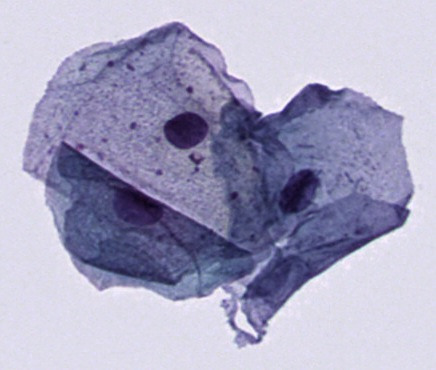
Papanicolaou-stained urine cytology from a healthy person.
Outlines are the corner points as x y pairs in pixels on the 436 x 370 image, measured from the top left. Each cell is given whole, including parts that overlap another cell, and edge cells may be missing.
1. Superficial squamous epithelial cell: [72 54 52 76 35 105 21 152 22 167 61 196 98 214 119 230 142 234 151 241 232 257 253 254 293 233 300 221 316 210 311 202 300 200 295 181 295 164 271 124 257 111 252 89 229 75 225 55 218 47 204 42 186 21 172 22 116 44 93 43]
2. Superficial squamous epithelial cell: [402 116 384 110 374 101 351 89 332 92 320 84 306 85 285 108 277 111 276 116 269 120 264 120 260 111 241 99 232 98 221 110 222 122 212 134 214 173 223 184 232 223 231 237 221 261 223 283 230 296 230 301 224 303 223 309 236 333 236 345 239 349 260 345 266 337 274 311 309 280 409 222 409 205 416 194 416 183 404 146 405 119]
3. Superficial squamous epithelial cell: [55 152 44 179 46 203 54 213 60 240 71 255 76 269 87 276 96 289 146 287 166 298 183 301 204 297 218 286 238 281 254 270 256 260 251 254 138 187 116 179 80 151 64 145]
3 superficial squamous cells.